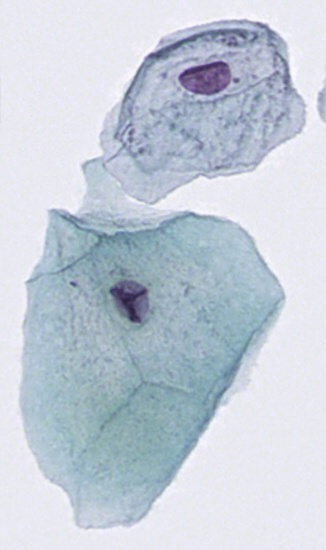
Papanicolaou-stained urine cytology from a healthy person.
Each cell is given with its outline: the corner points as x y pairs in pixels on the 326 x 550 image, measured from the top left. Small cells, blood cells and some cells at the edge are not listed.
1. Superficial squamous cell: [278 34 256 21 224 19 165 35 158 47 144 59 123 99 107 114 103 122 99 141 103 165 111 177 135 200 157 203 167 193 198 176 224 177 250 172 265 159 273 147 297 135 305 125 305 103 291 83 289 53]
2. Superficial squamous cell: [89 159 83 165 83 173 87 178 87 193 82 207 77 213 64 209 50 210 47 215 43 257 25 283 27 313 23 321 23 371 19 406 27 443 48 480 63 487 68 493 78 527 108 529 134 525 146 516 194 449 219 405 250 384 251 371 261 347 284 307 285 292 260 255 254 240 243 227 216 215 199 215 190 211 165 213 141 207 127 197 126 190 118 182 113 165 109 161]
In this view: 2 superficial squamous cells.